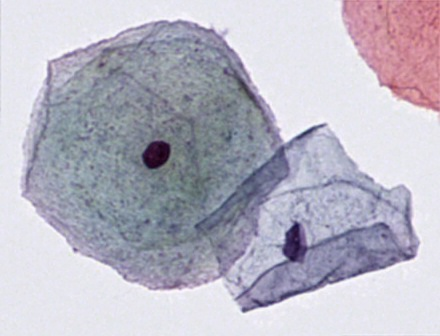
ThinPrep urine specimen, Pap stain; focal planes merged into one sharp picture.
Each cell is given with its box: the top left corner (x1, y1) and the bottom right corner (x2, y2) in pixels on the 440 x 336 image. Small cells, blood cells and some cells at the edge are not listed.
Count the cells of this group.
2 superficial squamous cells.
Superficial squamous epithelial cell at x1=22, y1=20, x2=290, y2=290
Superficial squamous epithelial cell at x1=200, y1=124, x2=420, y2=312